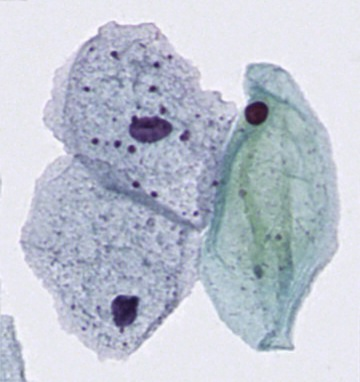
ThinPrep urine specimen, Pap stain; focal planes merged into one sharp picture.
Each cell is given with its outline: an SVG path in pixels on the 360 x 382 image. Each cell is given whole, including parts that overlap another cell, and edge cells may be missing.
1. Superficial squamous cell: d="M108 21L100 27L96 37L78 49L71 62L55 73L52 95L42 114L43 121L69 156L84 167L100 188L108 193L123 195L144 203L202 233L213 225L222 209L230 172V145L234 129L238 125V109L217 91L201 89L198 69L179 56L154 23L120 25L115 21Z"
2. Superficial squamous cell: d="M252 63L247 67L242 82L248 102L240 113V120L224 153L209 164L199 181L198 199L208 214L210 226L198 260V273L222 321L251 348L264 353L290 351L294 347V323L316 277L323 272L338 249V226L342 209L338 174L330 137L296 81L277 65Z"
3. Superficial squamous cell: d="M64 155L53 160L36 181L28 219L20 235L21 247L29 267L52 296L61 328L76 335L81 342L96 351L102 360L122 361L157 332L192 291L200 275L206 243L198 227L184 221L173 210L134 186L127 176L110 164L93 157Z"
3 superficial squamous cells.